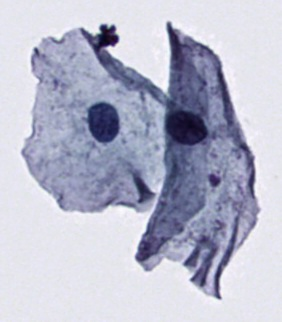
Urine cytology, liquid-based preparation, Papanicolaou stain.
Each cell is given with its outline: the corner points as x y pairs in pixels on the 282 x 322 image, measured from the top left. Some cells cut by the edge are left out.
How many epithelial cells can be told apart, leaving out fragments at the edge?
In this view: 2 superficial squamous cells.
- [43 39 35 47 31 57 31 69 37 77 37 93 32 115 33 132 23 145 22 151 35 181 65 211 95 213 109 206 121 205 149 213 159 200 159 194 178 199 189 208 197 207 205 193 205 170 197 155 197 148 203 140 203 129 196 118 175 107 156 84 133 69 121 65 111 55 111 35 93 35 77 27 59 39]: superficial squamous epithelial cell
- [168 23 171 59 169 93 165 108 167 145 163 155 167 174 153 207 147 231 139 243 137 262 144 269 151 269 161 260 171 259 184 267 192 284 204 294 217 299 220 273 259 221 261 206 255 194 255 157 237 121 220 58 209 47 201 45]: superficial squamous epithelial cell